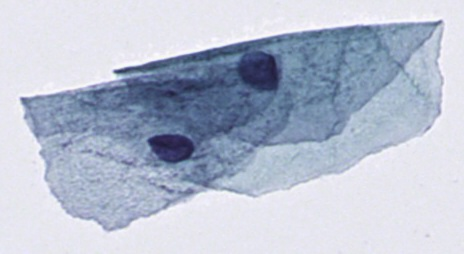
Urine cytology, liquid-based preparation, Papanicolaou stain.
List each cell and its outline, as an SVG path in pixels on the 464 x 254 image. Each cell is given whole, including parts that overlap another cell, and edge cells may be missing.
- d="M444 24L441 21L353 25L265 37L122 69L117 78L127 87L128 96L133 102L158 114L194 139L225 141L233 147L232 157L211 183V187L249 195H264L269 191L288 189L322 175L345 171L364 155L378 153L426 132L438 119L442 109V73L438 67Z": superficial squamous epithelial cell
- d="M284 109L275 93L264 89L255 72L247 67H228L199 79L166 81L131 77L50 95L25 97L22 101L26 125L40 142V155L46 164L44 178L51 192L72 216L96 221L106 231H119L136 219L162 212L172 205L192 199L206 189H231L250 167L257 149L271 144L286 123Z": superficial squamous epithelial cell
Cells identified: 2 superficial squamous cells.